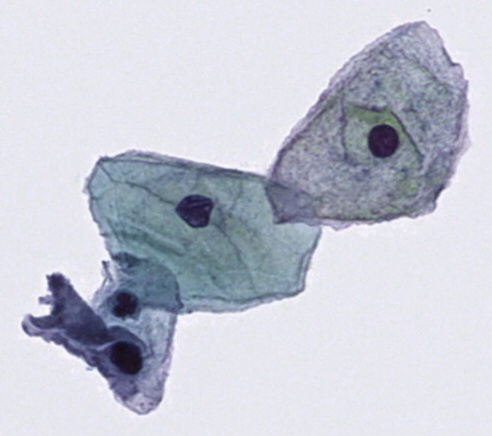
Urine cytology, liquid-based preparation, Papanicolaou stain.
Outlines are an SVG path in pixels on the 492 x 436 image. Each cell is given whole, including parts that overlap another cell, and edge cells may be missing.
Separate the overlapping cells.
3 superficial squamous cells.
Superficial squamous epithelial cell at d="M426 22H410L396 27L350 58L333 76L318 102L292 129L270 168L266 179V196L272 214L278 222L307 224L318 228L328 226L344 230L354 224H377L397 218H418L433 212L438 197L452 182L458 162L470 146V107L464 72L449 57L439 34Z"
Superficial squamous epithelial cell at d="M86 179L84 192L88 208L108 252L138 298L151 308L181 314L241 312L268 302L298 296L306 286V274L322 236L324 217L316 196L294 182L280 176L266 178L254 172L220 168L140 150H128L116 156L101 158Z"
Superficial squamous epithelial cell at d="M50 274L48 285L54 310L48 316H25L22 322L24 332L28 336L40 337L47 342L61 345L88 362L105 377L115 399L134 413L152 412L164 395L174 354V333L178 324V292L168 272L152 264H140L131 260L108 262L104 284L92 306L79 297L60 272Z"